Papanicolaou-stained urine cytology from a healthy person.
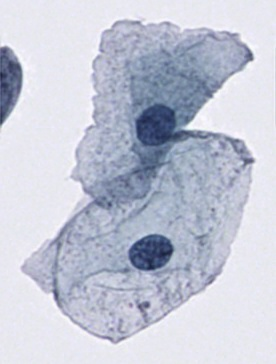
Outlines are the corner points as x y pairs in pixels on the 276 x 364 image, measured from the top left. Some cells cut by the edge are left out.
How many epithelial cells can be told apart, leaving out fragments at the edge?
Cells identified: 2 superficial squamous cells.
- [241 37 233 32 212 32 207 28 182 30 172 22 142 24 132 20 121 20 103 32 100 38 100 54 92 65 94 121 76 148 76 168 72 173 90 197 107 206 123 206 145 197 155 174 168 157 172 144 183 127 232 74 254 55]: superficial squamous cell
- [242 140 216 132 180 130 171 134 164 142 142 144 138 158 132 166 104 179 78 202 74 214 66 220 58 234 25 260 22 266 23 273 53 295 58 308 72 322 97 338 118 344 150 327 182 306 188 298 208 288 224 268 239 230 254 170 254 157]: superficial squamous cell